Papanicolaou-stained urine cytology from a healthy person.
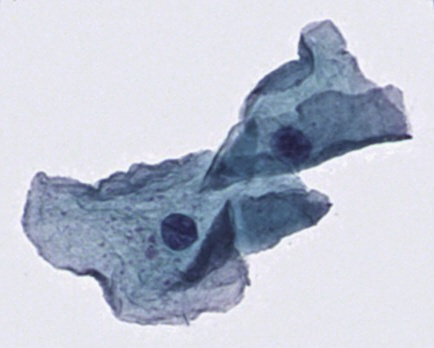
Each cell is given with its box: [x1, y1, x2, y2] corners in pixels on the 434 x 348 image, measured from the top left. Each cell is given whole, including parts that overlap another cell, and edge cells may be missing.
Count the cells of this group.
Cells identified: 2 superficial squamous cells.
Superficial squamous cells: [198, 20, 416, 194]; [23, 152, 307, 326]